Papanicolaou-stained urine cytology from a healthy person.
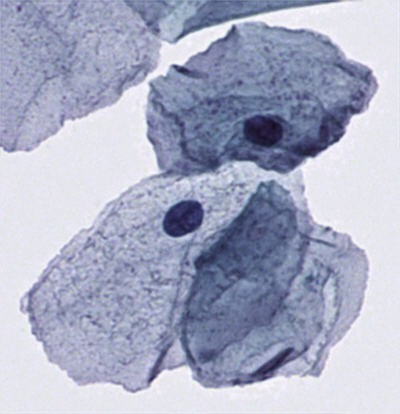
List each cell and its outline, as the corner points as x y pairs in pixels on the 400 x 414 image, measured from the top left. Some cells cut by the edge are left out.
- [376 78 367 66 346 58 337 44 322 33 310 29 269 27 256 21 239 23 204 52 183 65 171 65 162 76 150 82 146 103 146 135 156 149 156 159 161 169 169 174 191 177 212 173 232 161 246 161 266 172 284 175 296 171 302 161 314 157 342 137 351 117 368 107 378 88]: superficial squamous epithelial cell
- [297 172 270 175 264 167 252 161 220 163 209 170 198 169 191 163 180 163 128 187 121 196 103 208 92 226 76 234 50 259 38 281 20 303 21 309 30 319 33 335 42 344 47 357 54 365 62 367 79 385 117 383 128 392 140 393 162 371 184 367 189 363 200 363 219 354 225 346 246 334 268 305 283 294 296 269 302 246 304 187]: superficial squamous epithelial cell
2 superficial squamous cells.